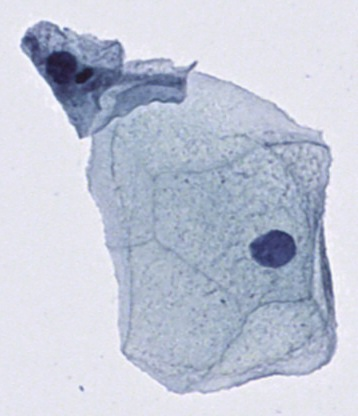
Papanicolaou-stained urine cytology from a healthy person.
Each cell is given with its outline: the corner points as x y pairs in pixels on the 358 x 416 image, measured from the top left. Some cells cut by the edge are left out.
Superficial squamous cell at [20 37 21 55 52 90 73 130 92 148 83 138 112 120 149 103 166 106 186 100 190 93 191 74 198 66 194 62 169 63 157 57 142 57 128 61 123 58 118 44 111 37 75 35 68 28 41 18 29 23]
Superficial squamous cell at [116 88 112 93 114 113 91 138 87 186 101 211 105 244 111 252 119 288 117 323 122 352 136 367 170 391 179 394 216 392 272 374 301 376 326 365 333 358 337 348 337 324 333 307 331 270 325 254 323 237 325 187 329 178 331 152 321 134 312 128 295 124 273 102 251 94 236 84 208 76 193 68 179 70 172 79 165 82]
Cells identified: 2 superficial squamous cells.